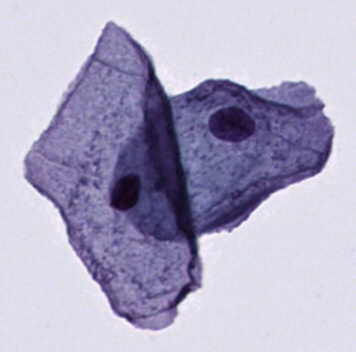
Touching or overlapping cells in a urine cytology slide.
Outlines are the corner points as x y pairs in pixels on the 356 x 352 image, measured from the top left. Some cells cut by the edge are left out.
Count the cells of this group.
In this view: 2 superficial squamous cells.
- [314 88 306 82 284 82 268 88 248 90 229 80 206 80 200 82 196 88 172 98 166 98 162 92 152 92 146 100 144 130 140 140 123 150 112 177 110 197 114 205 141 232 156 240 198 240 202 234 236 229 270 195 316 176 326 166 332 152 334 124 326 118 322 100]: superficial squamous cell
- [110 22 102 30 91 56 67 87 51 122 28 150 22 164 22 174 61 212 69 241 107 296 112 310 142 330 164 330 175 320 179 303 204 282 204 264 198 246 199 234 188 197 188 180 180 156 180 144 174 130 168 96 159 82 150 54 120 24]: superficial squamous cell